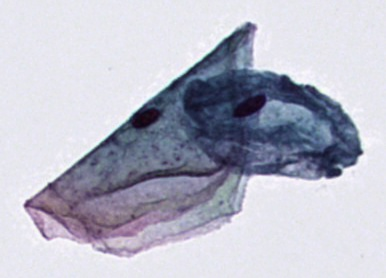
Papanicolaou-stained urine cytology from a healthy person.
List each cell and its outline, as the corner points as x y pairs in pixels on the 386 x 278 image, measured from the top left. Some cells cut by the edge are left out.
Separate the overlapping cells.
Cells identified: 2 superficial squamous cells.
1. Superficial squamous epithelial cell: [186 91 183 111 189 135 205 153 235 173 283 175 307 181 333 179 357 163 363 148 359 132 341 105 315 87 301 85 279 73 243 69 225 74 215 81 196 83]
2. Superficial squamous epithelial cell: [245 65 210 75 205 64 201 63 146 102 101 145 27 201 25 211 40 234 46 239 65 237 92 245 103 253 132 257 159 245 200 237 225 226 241 211 245 197 249 158 243 141 245 111 253 96 253 71]